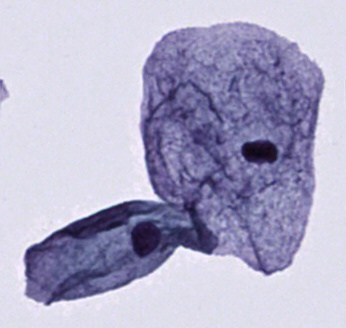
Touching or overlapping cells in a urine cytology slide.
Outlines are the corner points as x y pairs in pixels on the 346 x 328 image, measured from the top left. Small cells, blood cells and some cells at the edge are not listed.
Superficial squamous epithelial cell at [172 31 158 41 143 68 143 102 139 126 145 144 145 163 151 185 161 199 191 214 195 226 207 233 213 241 214 253 235 256 265 274 285 270 301 246 313 204 313 144 317 106 325 78 314 61 309 60 300 47 279 34 255 24 225 22 215 26]
Superficial squamous epithelial cell at [217 241 190 204 121 202 78 220 67 228 59 229 27 250 25 294 43 304 103 294 147 275 162 265 179 246 205 254 217 254]
In this view: 2 superficial squamous cells.